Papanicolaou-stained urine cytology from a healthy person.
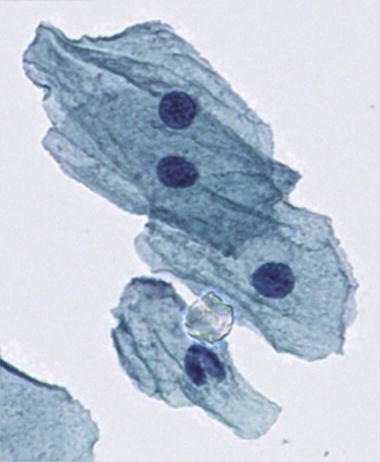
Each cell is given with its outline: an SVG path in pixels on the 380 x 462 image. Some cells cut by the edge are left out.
- d="M40 24L22 57V66L31 82L44 91L42 101L52 123L50 132L63 151L59 161L67 174L106 199L114 201L125 211L146 215L154 221L171 225L222 253H234L244 243L261 236L274 223V211L300 179L294 169L280 164L273 158L272 129L234 93L193 46L176 35L168 23L144 21L110 37L78 39L65 37L49 23Z": superficial squamous epithelial cell
- d="M46 129L39 143L42 151L66 176L90 193L140 221L186 237L207 251L232 256L283 210L290 199L297 170L282 166L275 158L245 141L229 121L199 99L163 80H136L119 84L102 94L91 95Z": superficial squamous epithelial cell
- d="M135 237L136 253L153 272L182 280L212 308L227 313L238 325L258 331L279 352L296 355L308 361H320L343 349L345 333L358 314V281L327 216L312 213L281 199L266 203L241 201L231 193V189L254 185L250 179L233 176L227 178L219 188L194 189L178 203L154 210L144 229Z": superficial squamous epithelial cell
- d="M132 279L120 302L112 309L116 320L112 339L118 361L134 385L171 407L196 405L231 428L240 438L262 437L278 419L280 409L272 399L263 396L251 386L235 366L228 343V336L234 329V318L226 305L209 297L188 307L171 282L156 277Z": superficial squamous epithelial cell
4 superficial squamous cells.